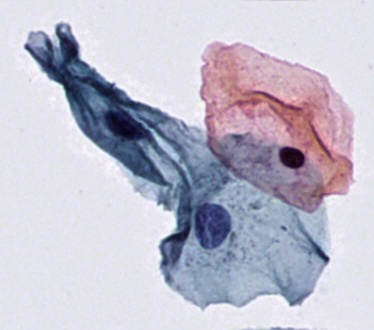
Urine cytology, liquid-based preparation, Papanicolaou stain.
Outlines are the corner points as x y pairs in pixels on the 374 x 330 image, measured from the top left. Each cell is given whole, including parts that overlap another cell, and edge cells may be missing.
Superficial squamous epithelial cell at [207 46 201 55 199 99 205 103 207 142 218 162 233 175 304 211 313 210 326 197 345 195 353 183 355 119 342 96 333 89 327 78 302 65 269 57 243 43 229 45 216 42]
Superficial squamous epithelial cell at [32 33 24 45 41 71 64 89 84 136 115 158 128 182 142 196 160 205 162 211 168 211 178 218 199 214 217 197 227 184 230 174 228 157 218 140 194 127 187 127 149 105 136 104 122 89 83 64 79 43 70 25 59 24 54 30 54 41 44 32]
Superficial squamous epithelial cell at [207 138 211 154 210 165 203 174 193 177 176 208 177 228 159 244 161 273 173 291 193 305 201 307 213 303 229 303 242 307 256 297 275 294 281 295 290 305 301 305 314 291 331 255 331 233 323 207 323 191 316 175 311 169 285 159 271 143 258 137 223 135]
3 superficial squamous cells.